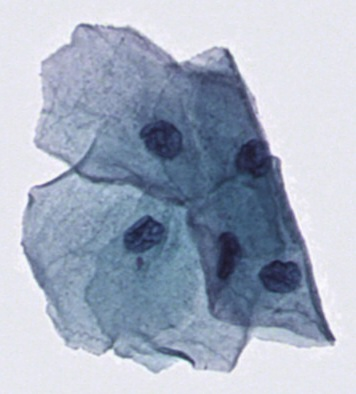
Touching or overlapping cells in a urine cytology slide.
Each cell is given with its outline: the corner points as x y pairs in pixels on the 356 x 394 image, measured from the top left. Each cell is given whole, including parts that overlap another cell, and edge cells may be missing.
Superficial squamous cell at [78 26 72 34 72 41 49 56 40 68 44 106 38 118 34 145 50 156 66 162 77 174 94 185 134 187 156 199 188 207 202 203 228 175 238 151 252 129 252 112 243 95 237 89 210 89 189 61 176 63 158 45 132 27 86 23]
Superficial squamous cell at [210 48 183 63 166 85 158 104 158 138 175 182 186 195 202 227 207 229 216 243 231 254 270 258 286 249 273 184 272 149 233 51 226 48]
Superficial squamous cell at [97 132 89 149 78 162 57 177 39 182 30 189 26 201 22 241 29 265 45 295 46 313 67 347 87 355 94 355 101 350 112 350 117 356 125 357 139 350 162 330 185 318 200 287 199 274 206 262 207 229 200 218 192 192 170 165 151 151 124 138]
Superficial squamous cell at [247 136 199 135 178 142 168 153 160 173 138 202 116 240 101 255 90 286 89 301 105 324 117 354 151 370 182 365 199 367 209 372 231 372 240 360 250 337 261 289 278 267 284 250 260 151 256 143]
Superficial squamous cell at [274 157 243 175 221 182 201 201 194 203 188 211 190 230 195 237 206 273 208 303 212 313 218 318 242 326 264 341 284 343 302 349 330 347 335 341 334 334 324 315 308 249 282 185 280 162]
5 superficial squamous cells.